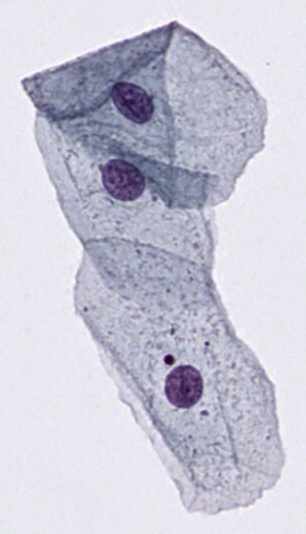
ThinPrep urine specimen, Pap stain; focal planes merged into one sharp picture.
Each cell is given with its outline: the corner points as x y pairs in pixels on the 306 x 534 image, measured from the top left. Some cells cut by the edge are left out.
Superficial squamous epithelial cell at [23 82 35 107 56 123 65 145 117 171 134 176 171 208 200 208 225 203 232 197 246 165 265 149 268 112 266 97 220 50 184 23 186 21 155 30 123 46 71 60]
Superficial squamous epithelial cell at [41 101 33 110 32 120 44 165 52 178 56 197 67 221 105 284 120 297 157 320 170 320 186 310 212 303 218 291 215 274 217 233 214 205 219 174 167 162 132 148 93 116 62 99 49 98]
Superficial squamous epithelial cell at [86 241 85 257 75 277 73 289 75 312 88 327 99 349 101 363 116 384 120 399 151 440 163 467 178 488 185 509 212 515 255 503 269 487 274 486 285 464 285 451 279 434 275 405 275 387 252 351 236 337 211 277 210 268 186 260 169 249 126 237 94 237]
Cells identified: 3 superficial squamous cells.